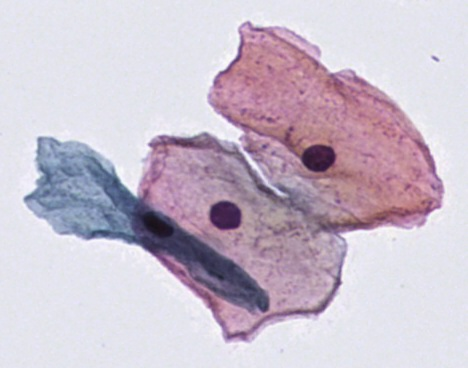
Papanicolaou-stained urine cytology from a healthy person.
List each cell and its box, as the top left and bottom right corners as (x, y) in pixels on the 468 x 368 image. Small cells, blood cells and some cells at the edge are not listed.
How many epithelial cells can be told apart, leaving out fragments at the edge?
Cells identified: 2 superficial squamous cells.
1. Superficial squamous epithelial cell: (208, 22), (444, 234)
2. Superficial squamous epithelial cell: (138, 132), (348, 344)